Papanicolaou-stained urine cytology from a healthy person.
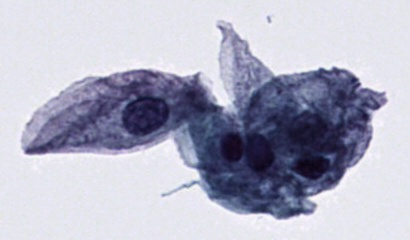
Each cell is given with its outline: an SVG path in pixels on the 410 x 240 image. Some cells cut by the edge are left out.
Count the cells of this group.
Cells identified: 4 superficial squamous cells.
1. Superficial squamous epithelial cell: d="M217 22L215 27L219 40V77L242 123L287 183L309 194L326 193L340 181L347 168V155L335 131L318 112L296 98L245 47L242 35L236 27L225 20Z"
2. Superficial squamous epithelial cell: d="M215 98L203 74L182 78L156 70H129L104 78L79 80L43 104L30 117L21 136V147L31 156L82 152L124 154L153 147L171 136L183 124L215 106Z"
3. Superficial squamous epithelial cell: d="M343 68H321L271 78L252 95L236 104L235 112L243 132V151L251 167L284 174L298 191L306 196H314L336 187L344 173L359 162L371 144L373 114L385 105L387 100L384 93L362 87L353 72Z"
4. Superficial squamous epithelial cell: d="M186 102L183 120L173 136L185 164L198 170L203 190L208 197L231 212L239 214H271L278 218H294L315 210V203L303 192L300 180L289 165L291 150L288 144L267 126L265 109L260 101L235 108H224L211 96L197 94Z"